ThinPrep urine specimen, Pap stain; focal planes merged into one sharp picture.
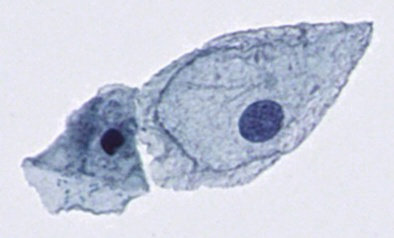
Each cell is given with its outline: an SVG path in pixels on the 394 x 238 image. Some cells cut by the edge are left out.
- d="M372 25L367 21H334L233 31L209 40L202 48L179 57L162 68L137 93V137L149 157L151 181L167 189L193 191L199 187H241L258 178L280 157L303 143L319 125L370 44Z": superficial squamous epithelial cell
- d="M135 90L117 83L101 87L92 100L69 115L64 131L51 147L22 161L24 174L39 191L44 205L51 213H122L132 199L149 191L151 185L137 146L139 96Z": superficial squamous epithelial cell
In this view: 2 superficial squamous cells.